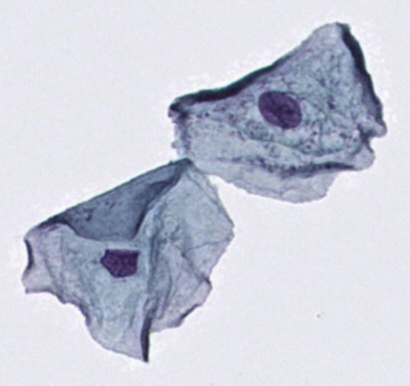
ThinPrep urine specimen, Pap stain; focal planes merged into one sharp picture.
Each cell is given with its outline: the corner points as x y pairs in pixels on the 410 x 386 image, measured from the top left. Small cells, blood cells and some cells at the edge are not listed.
- [346 23 322 25 299 47 271 66 228 87 204 89 174 100 169 108 169 119 175 127 175 155 213 177 233 183 247 193 291 203 310 203 319 200 339 173 363 171 370 167 375 159 371 141 384 136 387 127 383 118 383 105 375 95 363 51]: superficial squamous cell
- [186 159 148 171 27 231 23 240 29 253 29 261 22 276 24 290 27 293 49 293 62 303 76 306 83 313 87 329 97 343 109 351 147 361 149 337 157 331 178 328 209 297 211 273 219 257 233 241 235 233 233 219 221 202 217 189 206 174]: superficial squamous cell
Cells identified: 2 superficial squamous cells.